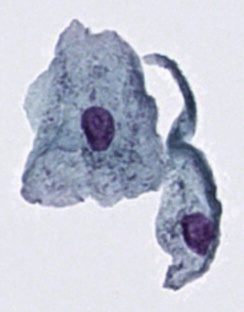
Urine cytology, liquid-based preparation, Papanicolaou stain.
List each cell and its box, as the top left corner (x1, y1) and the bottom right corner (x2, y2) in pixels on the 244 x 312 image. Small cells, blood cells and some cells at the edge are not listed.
- x1=20, y1=20, x2=170, y2=208: superficial squamous epithelial cell
- x1=156, y1=144, x2=224, y2=290: superficial squamous epithelial cell
In this view: 2 superficial squamous cells.